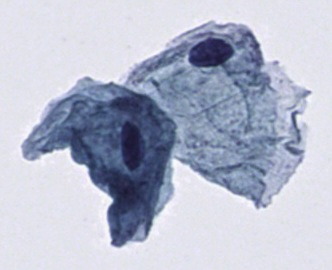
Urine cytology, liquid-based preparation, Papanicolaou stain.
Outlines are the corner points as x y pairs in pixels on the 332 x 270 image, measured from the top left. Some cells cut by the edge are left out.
Superficial squamous epithelial cell at [206 22 171 41 164 53 135 66 126 79 132 111 151 140 168 149 174 159 193 168 206 181 226 187 229 191 246 197 257 208 266 209 304 157 308 141 304 113 310 93 306 88 294 85 280 65 263 59 258 41 249 28 240 23]
Superficial squamous epithelial cell at [84 77 71 90 51 99 45 105 40 120 20 146 21 155 29 161 35 161 52 151 69 148 74 163 88 169 90 182 112 198 107 212 110 246 120 249 124 241 142 243 150 233 152 221 167 207 174 194 170 157 176 137 173 132 176 124 147 94 135 93 119 85 116 80 97 81]
In this view: 2 superficial squamous cells.